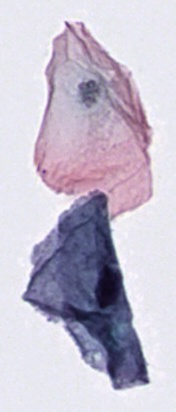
Papanicolaou-stained urine cytology from a healthy person.
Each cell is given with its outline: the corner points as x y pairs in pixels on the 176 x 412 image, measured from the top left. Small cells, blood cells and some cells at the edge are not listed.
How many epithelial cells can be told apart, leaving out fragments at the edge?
2 superficial squamous cells.
Superficial squamous cell at [72 20 52 40 52 56 46 68 48 102 34 146 34 169 52 191 66 196 98 196 103 200 108 215 119 216 147 203 154 192 148 153 152 142 152 130 130 72 96 42 83 23]
Superficial squamous cell at [90 192 65 210 58 219 54 232 34 247 30 256 34 269 22 298 42 316 66 328 76 342 85 363 106 373 110 384 116 389 127 390 147 384 146 358 133 328 132 310 124 290 124 279 110 229 111 204 104 193]